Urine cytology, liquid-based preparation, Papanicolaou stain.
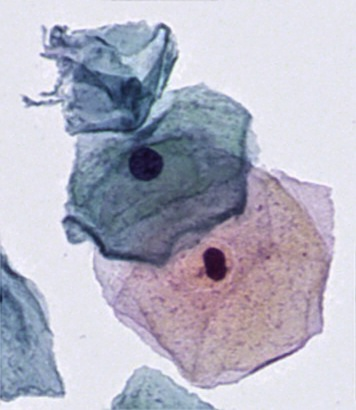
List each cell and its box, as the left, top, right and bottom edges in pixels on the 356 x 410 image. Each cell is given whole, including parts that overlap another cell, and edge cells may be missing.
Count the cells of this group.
3 superficial squamous cells.
Superficial squamous cells: left=43, top=21, right=178, bottom=135; left=66, top=85, right=258, bottom=267; left=92, top=160, right=334, bottom=389